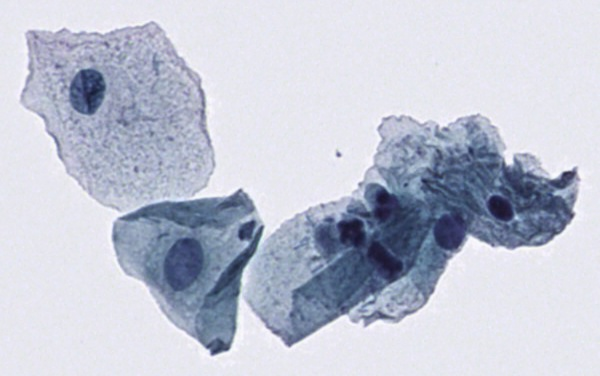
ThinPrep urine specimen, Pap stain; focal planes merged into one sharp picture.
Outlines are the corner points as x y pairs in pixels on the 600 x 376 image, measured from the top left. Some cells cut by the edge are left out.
- [29 30 26 35 28 76 22 88 20 103 25 109 42 118 48 134 56 142 63 164 88 194 116 212 132 214 164 202 189 200 206 188 214 171 214 150 206 128 206 102 202 82 196 72 177 55 163 29 151 22 142 26 116 29 108 34 70 32 64 28 54 32]: superficial squamous cell
- [436 148 422 171 422 200 428 205 444 209 458 222 477 232 485 242 509 249 544 246 554 242 567 226 579 181 578 167 551 179 536 158 525 152 512 153 510 165 506 166 502 155 488 146 485 136 471 122 465 123 464 139 460 144 442 144]: superficial squamous cell
- [494 124 476 116 462 118 441 128 430 122 419 123 410 116 397 118 395 115 387 115 382 118 379 128 382 144 378 147 375 162 366 171 366 178 336 235 332 258 336 300 354 319 371 323 399 322 403 317 420 311 436 292 444 267 467 242 473 223 499 178 508 143]: superficial squamous cell
- [410 192 396 192 375 208 368 208 360 200 338 198 286 219 261 243 247 263 242 278 246 304 288 347 353 310 410 270 425 235 429 218 427 209]: superficial squamous cell
- [118 218 112 226 112 242 120 268 127 275 147 285 154 294 158 306 170 320 194 336 207 351 214 354 228 351 234 341 238 325 238 298 242 289 242 272 262 234 262 221 250 196 245 192 238 192 226 198 154 202]: superficial squamous cell
In this view: 5 superficial squamous cells.